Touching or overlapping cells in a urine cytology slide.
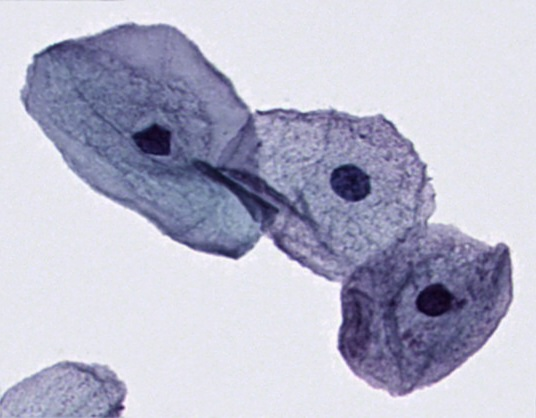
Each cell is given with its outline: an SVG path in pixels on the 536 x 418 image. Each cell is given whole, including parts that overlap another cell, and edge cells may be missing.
Superficial squamous epithelial cell at d="M32 59L26 73V84L22 89V101L26 111L56 145L72 171L104 197L140 213L179 243L196 251L225 257H242L259 242L271 222L280 215L281 204L262 190L254 175V162L260 139L252 123L250 109L237 94L230 79L208 62L198 47L176 28L162 23H125L90 37L54 44Z"
Superficial squamous epithelial cell at d="M250 114L248 121L222 154L217 172L266 235L288 257L330 281L372 288L392 285L407 276L423 253L428 219L436 205L434 185L426 173L425 165L407 138L386 117L380 115L354 117L334 109H271Z"
Superficial squamous epithelial cell at d="M508 245L483 243L452 225L422 223L402 233L396 241L356 267L342 287V325L338 332V351L353 374L374 389L404 397L416 389L434 385L466 363L491 337L512 304L514 289Z"
3 superficial squamous cells.